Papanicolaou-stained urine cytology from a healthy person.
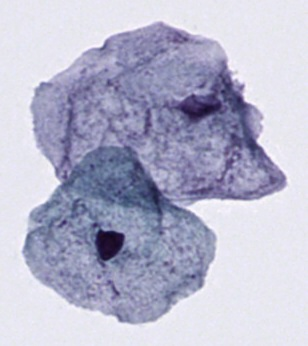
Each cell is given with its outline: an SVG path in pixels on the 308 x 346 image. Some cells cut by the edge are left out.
Superficial squamous epithelial cell at d="M30 105L34 137L40 151L55 168L58 179L82 195L116 201L138 209L158 211L170 203L188 207L203 199L252 201L275 193L286 185L285 174L258 143V136L262 131V115L244 98L241 83L228 69V59L224 50L214 40L191 35L164 23H153L148 27L118 33L102 47L86 51L60 75L40 84Z"
Superficial squamous epithelial cell at d="M105 145L84 155L47 202L31 210L22 255L34 277L69 303L82 309L104 313L123 323H151L171 310L179 300L202 289L206 273L216 254V237L200 218L162 198L135 152L124 145Z"
Cells identified: 2 superficial squamous cells.